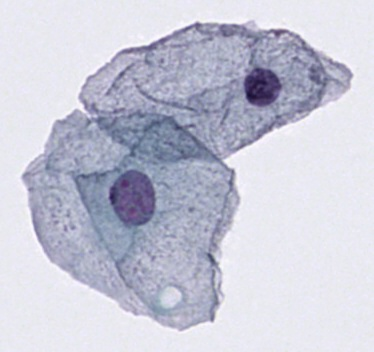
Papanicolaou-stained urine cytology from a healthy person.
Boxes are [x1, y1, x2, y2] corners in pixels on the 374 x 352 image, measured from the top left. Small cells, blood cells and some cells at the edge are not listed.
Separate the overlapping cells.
In this view: 2 superficial squamous cells.
- [79, 22, 353, 160]: superficial squamous cell
- [23, 110, 241, 330]: superficial squamous cell